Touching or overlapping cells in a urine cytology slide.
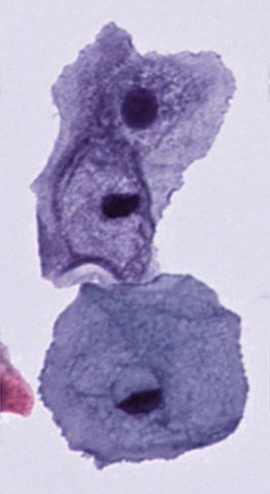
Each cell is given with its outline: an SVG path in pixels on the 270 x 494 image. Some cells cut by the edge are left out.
1. Superficial squamous epithelial cell: d="M219 54L208 50L194 54H145L138 49L133 34L115 25H107L99 31L96 40L79 50L75 59L61 71L51 88L52 99L59 109L57 138L48 159L32 182V191L38 203L42 276L50 278L58 290L84 279L122 289L149 284L161 278L162 264L153 245L156 225L164 213L168 199L185 187V169L204 160L212 151L221 135L236 94V74L224 66L225 61Z"
2. Superficial squamous epithelial cell: d="M191 275L162 273L147 283H118L109 287L84 285L79 289L76 300L59 314L53 323V340L45 351V361L39 375V401L52 414L69 447L91 458L98 467H105L115 461L139 463L148 459H175L186 451L201 449L227 438L243 417L249 382L243 369L241 319L235 311H229L219 303V297L213 289Z"
Cells identified: 2 superficial squamous cells.